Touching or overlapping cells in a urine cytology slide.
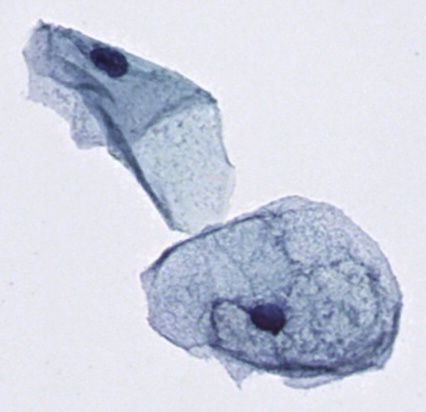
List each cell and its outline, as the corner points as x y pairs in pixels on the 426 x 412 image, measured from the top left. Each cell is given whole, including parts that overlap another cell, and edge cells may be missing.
- [38 23 23 49 29 68 27 98 61 114 69 124 73 142 79 147 105 146 113 158 133 172 171 230 181 234 199 234 222 223 229 210 235 186 235 172 225 154 223 120 215 98 174 70 142 60 121 48 103 44 70 28 46 22]: superficial squamous epithelial cell
- [141 274 140 281 147 296 149 326 165 340 197 358 218 359 237 384 245 382 254 372 267 372 281 376 288 386 297 390 310 390 353 374 381 369 392 354 403 312 401 288 379 246 339 209 303 196 279 198 255 211 203 229 193 237 166 249]: superficial squamous epithelial cell
2 superficial squamous cells.